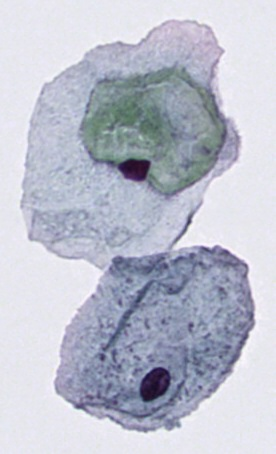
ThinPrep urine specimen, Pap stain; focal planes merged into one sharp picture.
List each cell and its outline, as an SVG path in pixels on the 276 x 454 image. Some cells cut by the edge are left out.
Superficial squamous epithelial cell at d="M209 26L196 21H167L154 27L146 39L138 44L117 41L98 46L85 54L78 64L42 87L28 129V151L20 205L28 235L32 240L59 257L84 259L102 269L141 267L149 273H156L164 265L167 255L176 247L204 201L208 179L228 170L240 157V135L234 121L222 113L216 89V69L222 57V49Z"
Superficial squamous epithelial cell at d="M246 262L224 247H179L150 257L115 259L102 275L93 295L81 306L64 332L60 346V365L54 377V389L58 395L86 414L98 419H109L131 431L147 433L178 429L182 420L197 410L228 379L254 328L256 306Z"
In this view: 2 superficial squamous cells.